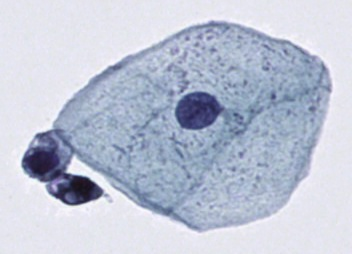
Touching or overlapping cells in a urine cytology slide.
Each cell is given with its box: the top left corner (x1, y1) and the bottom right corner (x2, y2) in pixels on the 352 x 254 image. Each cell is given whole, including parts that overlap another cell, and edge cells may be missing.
Urothelial cell: x1=22, y1=129, x2=74, y2=181
Superficial squamous epithelial cell: x1=55, y1=21, x2=332, y2=231
Cells identified: 1 superficial squamous cell and 1 urothelial cell.